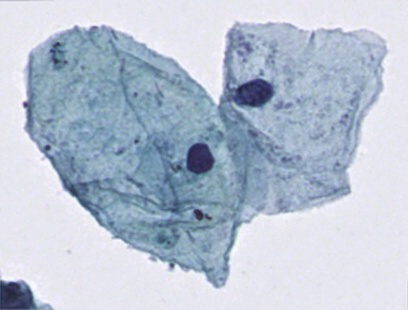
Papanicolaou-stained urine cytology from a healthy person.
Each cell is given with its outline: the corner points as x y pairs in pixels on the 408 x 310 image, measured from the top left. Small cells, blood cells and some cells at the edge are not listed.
1. Superficial squamous epithelial cell: [234 24 229 28 226 37 218 121 230 154 239 167 245 202 257 213 281 215 313 209 346 196 350 191 348 169 360 143 364 117 378 101 382 91 385 41 380 35 366 29 304 31 288 23]
2. Superficial squamous epithelial cell: [47 38 31 51 26 67 26 131 61 177 65 190 77 198 79 204 112 235 164 263 186 271 201 271 212 285 222 287 230 275 230 253 238 229 259 213 267 197 268 145 262 133 232 106 214 104 207 90 174 59 148 49 125 33 97 25 66 29]
Cells identified: 2 superficial squamous cells.